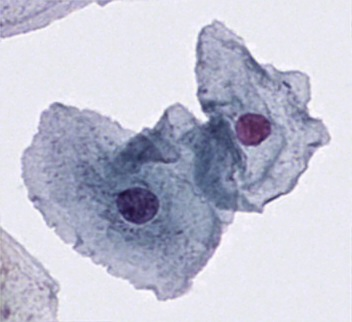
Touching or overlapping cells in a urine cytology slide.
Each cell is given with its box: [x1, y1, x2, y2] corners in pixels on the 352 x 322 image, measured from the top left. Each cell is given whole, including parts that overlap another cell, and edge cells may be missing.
Superficial squamous cells: [192, 21, 330, 213]; [22, 103, 244, 301]
2 superficial squamous cells.